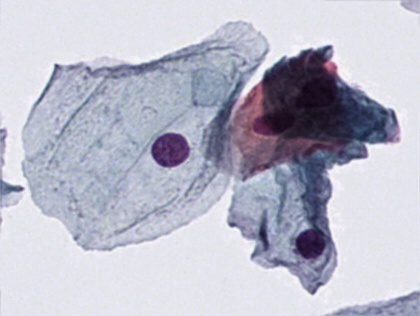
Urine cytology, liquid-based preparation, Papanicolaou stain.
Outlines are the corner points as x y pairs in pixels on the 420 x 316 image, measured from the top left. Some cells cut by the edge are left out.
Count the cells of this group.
In this view: 4 superficial squamous cells.
Superficial squamous cell at [262 79 261 106 274 130 291 135 324 135 364 142 392 142 399 138 401 122 395 111 354 87 332 60 315 48 301 47 289 51]
Superficial squamous cell at [333 49 327 46 282 62 266 73 241 98 219 110 205 123 200 135 200 146 205 154 238 180 271 171 336 167 366 160 370 151 362 139 340 86 339 63]
Superficial squamous cell at [252 25 246 22 230 22 194 46 181 48 159 60 143 64 126 64 100 56 92 62 56 65 22 128 22 171 36 206 46 216 63 223 80 247 86 250 115 250 120 246 155 240 186 226 219 202 232 178 248 178 274 166 276 161 250 142 250 127 235 114 238 94 260 68 268 52 265 38]
Superficial squamous cell at [239 178 232 190 227 218 230 225 253 242 253 262 262 268 288 268 296 274 307 291 312 294 318 292 330 280 338 263 338 251 330 234 326 210 332 194 328 178 329 166 316 158 305 158 288 164 278 162 249 178]